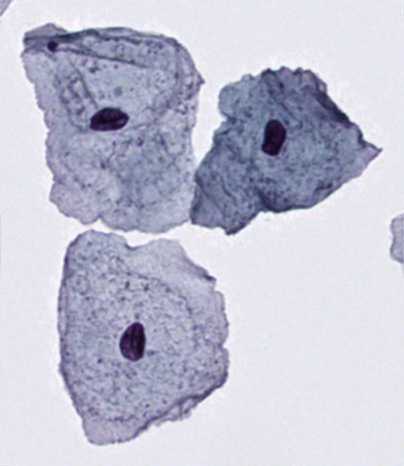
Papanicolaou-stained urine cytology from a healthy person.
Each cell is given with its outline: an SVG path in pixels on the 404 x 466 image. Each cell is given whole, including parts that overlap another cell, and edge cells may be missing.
Superficial squamous cell at d="M28 32L22 47V63L34 85L36 103L48 128L46 165L54 176L48 197L66 217H72L84 225L103 223L114 231H144L163 235L186 223L192 215L194 201L200 193V176L192 151V132L196 124L202 79L185 48L166 35L134 31L117 25L68 33L56 24L48 23Z"
Superficial squamous cell at d="M380 147L363 139L360 127L336 107L323 80L310 70L270 69L256 77H244L225 86L218 95V107L224 115V121L214 133L212 149L198 166L196 195L190 219L200 227L224 229L234 235L244 229L260 211L284 213L294 209H306L320 203L338 187L358 176L380 153Z"
Superficial squamous cell at d="M91 230L80 233L68 245L64 256L58 295L59 370L68 395L82 419L84 433L89 442L96 445H115L133 440L154 425L185 419L200 401L224 385L228 379L230 355L224 346L228 336V319L224 297L211 272L194 263L184 247L175 240L163 237L142 245H131L122 235Z"
In this view: 3 superficial squamous cells.